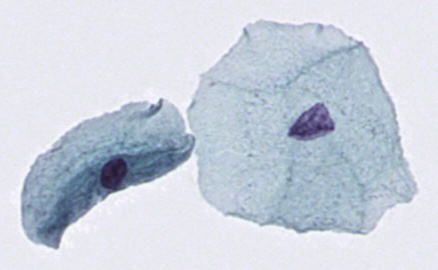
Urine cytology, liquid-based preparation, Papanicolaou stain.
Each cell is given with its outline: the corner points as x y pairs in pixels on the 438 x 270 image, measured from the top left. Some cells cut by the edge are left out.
- [248 24 228 54 201 76 187 110 196 140 195 157 201 195 223 214 259 225 278 225 298 233 337 231 365 235 371 232 384 212 398 203 411 200 417 192 417 185 403 155 395 107 382 87 374 59 363 43 353 40 331 25 292 25 275 21]: superficial squamous cell
- [178 108 166 99 150 103 135 101 113 113 88 119 63 135 50 150 38 156 23 184 21 223 25 235 39 245 57 249 68 226 85 215 93 205 115 191 148 183 187 161 195 139 187 133]: superficial squamous cell
2 superficial squamous cells.